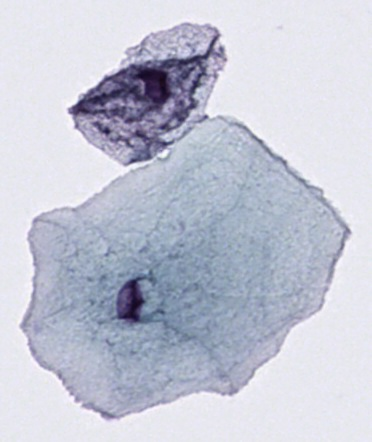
Papanicolaou-stained urine cytology from a healthy person.
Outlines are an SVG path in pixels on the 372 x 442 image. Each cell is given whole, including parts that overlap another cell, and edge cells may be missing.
- d="M215 27L180 23L147 36L132 49V63L104 77L99 84L84 93L70 109L77 130L90 143L121 165H137L151 161L172 149L190 129L203 121L204 107L226 64V52L220 41V33Z": superficial squamous epithelial cell
- d="M232 117L201 115L178 135L166 154L124 173L84 204L46 211L32 221L28 231V243L34 260L32 299L22 319V330L28 337L30 353L34 359L57 375L80 407L96 411L108 419H121L198 391L234 395L251 380L262 363L280 351L291 328L318 313L324 305L334 268L349 241L350 229L318 187L296 173L249 128Z": superficial squamous epithelial cell
In this view: 2 superficial squamous cells.